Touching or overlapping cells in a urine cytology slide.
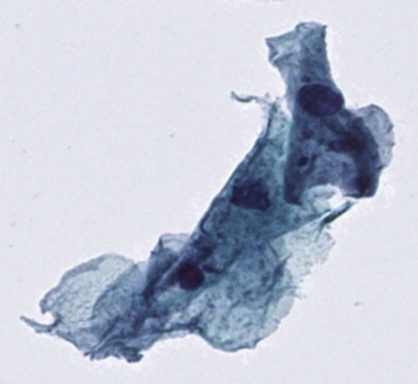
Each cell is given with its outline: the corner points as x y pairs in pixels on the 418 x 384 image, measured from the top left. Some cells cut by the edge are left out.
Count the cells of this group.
Cells identified: 3 superficial squamous cells.
- [267 38 265 47 269 62 285 81 285 104 291 115 283 167 283 188 289 197 297 196 307 190 325 186 337 188 352 198 373 196 377 191 382 169 393 157 395 144 393 124 384 110 374 104 359 110 346 108 344 98 331 74 327 57 327 31 323 25 305 22 291 32]: superficial squamous epithelial cell
- [279 94 275 95 270 109 229 170 197 229 194 243 213 249 266 249 290 235 315 230 340 201 343 193 341 179 306 136 292 107]: superficial squamous epithelial cell
- [216 193 206 200 195 223 187 232 161 233 152 241 143 278 143 307 149 332 153 335 174 339 197 336 217 349 245 349 273 335 281 328 303 287 304 277 298 259 294 230 282 214 274 209 254 206]: superficial squamous epithelial cell